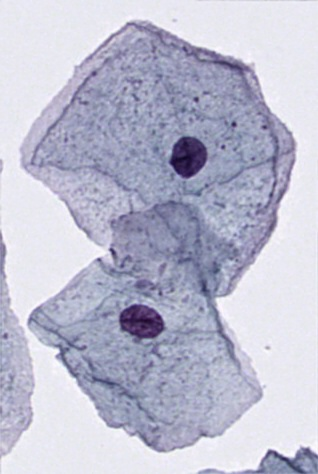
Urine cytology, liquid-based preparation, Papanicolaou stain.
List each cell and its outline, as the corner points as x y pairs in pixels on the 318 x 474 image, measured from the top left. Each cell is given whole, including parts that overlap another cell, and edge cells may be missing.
1. Superficial squamous cell: [129 21 80 63 63 91 44 108 23 141 21 165 29 175 62 199 79 227 109 251 107 257 111 265 119 271 141 277 166 275 172 281 211 298 224 297 236 289 277 226 277 213 280 201 289 187 297 145 291 132 274 116 264 101 261 85 251 65 193 46 143 19]
2. Superficial squamous cell: [185 201 165 201 123 215 115 225 108 253 79 271 61 292 41 303 27 319 27 325 34 336 58 350 60 361 74 374 84 394 90 397 109 427 139 438 156 451 174 451 190 447 203 437 220 436 263 395 250 359 239 349 215 303 215 297 221 294 225 247 197 209]
Cells identified: 2 superficial squamous cells.